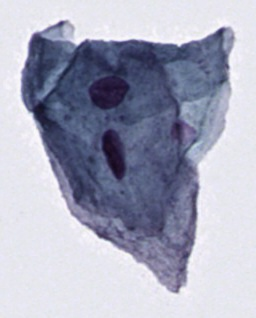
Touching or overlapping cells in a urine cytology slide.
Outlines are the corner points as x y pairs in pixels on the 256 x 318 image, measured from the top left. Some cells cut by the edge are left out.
- [73 22 61 21 45 27 33 37 28 46 20 94 23 103 35 112 41 97 54 84 80 46 73 44 76 30]: superficial squamous cell
- [231 27 221 27 200 40 186 44 151 42 156 49 159 70 177 94 180 105 210 94 227 83 229 58 234 42]: superficial squamous cell
- [229 64 222 62 165 84 138 98 128 108 127 126 141 140 165 156 187 162 199 169 218 145 226 127 230 90]: superficial squamous cell
- [83 43 41 97 34 116 52 155 63 169 72 203 84 212 154 239 158 236 180 180 183 133 179 98 162 76 157 64 155 46 150 41 131 39]: superficial squamous cell
- [36 114 43 152 54 171 72 217 111 246 144 264 171 293 177 293 178 296 190 275 198 231 202 169 195 154 188 149 142 133 71 123 45 114]: superficial squamous cell
5 superficial squamous cells.